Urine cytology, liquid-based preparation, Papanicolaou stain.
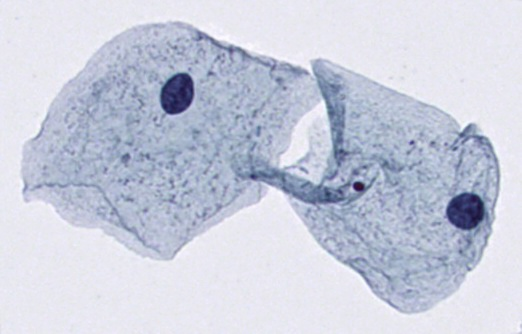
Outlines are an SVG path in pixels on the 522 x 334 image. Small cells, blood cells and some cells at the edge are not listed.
- d="M312 74L287 61L252 53L237 45L213 39L191 24L181 21L147 23L128 29L103 45L89 59L81 73L65 85L52 102L40 131L26 143L23 149V196L26 201L49 202L63 219L75 227L100 229L138 255L157 261H169L184 244L230 215L257 203L265 194L269 185V175L278 167L279 159L290 143L295 125L321 99V91Z": superficial squamous epithelial cell
- d="M313 59L312 73L327 110L326 148L321 149L319 147L318 128L311 125L307 131V149L296 164L281 167L258 147H253L234 157L233 166L237 173L246 179L260 181L284 191L293 202L297 215L323 249L359 273L374 294L403 313H422L454 294L485 251L499 196V163L493 145L475 125L460 127L451 116L432 105L391 91L331 61Z": superficial squamous epithelial cell
In this view: 2 superficial squamous cells.